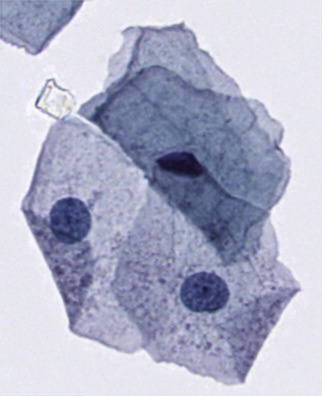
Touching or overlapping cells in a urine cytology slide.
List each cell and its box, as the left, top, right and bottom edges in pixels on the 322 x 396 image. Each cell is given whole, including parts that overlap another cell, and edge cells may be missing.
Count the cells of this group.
3 superficial squamous cells.
- left=79, top=24, right=291, bottom=260: superficial squamous cell
- left=21, top=94, right=222, bottom=354: superficial squamous cell
- left=111, top=180, right=301, bottom=386: superficial squamous cell